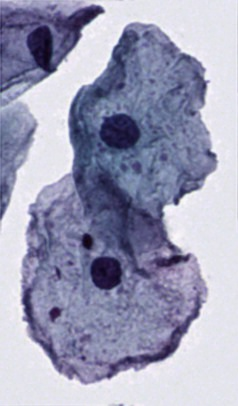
Urine cytology, liquid-based preparation, Papanicolaou stain.
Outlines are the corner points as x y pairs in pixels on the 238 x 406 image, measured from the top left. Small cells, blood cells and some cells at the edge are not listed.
Superficial squamous cell at [129 23 102 74 76 94 69 112 69 139 75 152 73 177 92 225 104 237 117 242 126 250 144 253 160 246 167 237 161 213 164 205 177 203 185 194 198 190 219 163 211 149 211 136 199 115 207 89 203 65 179 50 157 26 151 23]
Superficial squamous cell at [81 169 44 187 29 206 31 221 25 233 27 252 21 265 21 307 27 336 45 351 57 371 67 378 90 385 124 371 141 371 152 363 171 356 200 313 209 290 196 257 168 239 167 225 159 207 133 200 112 178 98 169]
Cells identified: 2 superficial squamous cells.